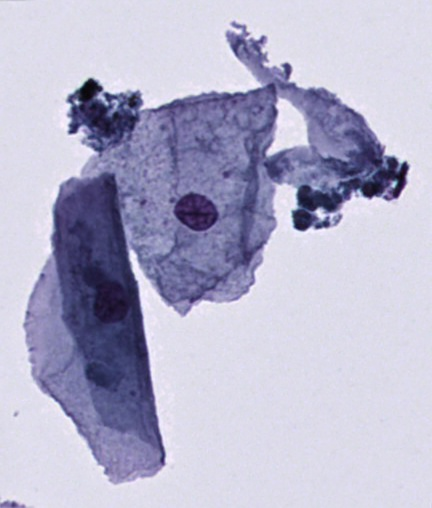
Papanicolaou-stained urine cytology from a healthy person.
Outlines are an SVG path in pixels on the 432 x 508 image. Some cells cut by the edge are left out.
- d="M272 86L230 94L206 92L174 100L165 106L143 110L122 138L90 158L82 168L80 180L87 204L96 213L112 216L120 222L126 242L140 262L142 272L156 288L160 298L179 314L190 312L202 300L232 302L250 289L254 274L261 264L264 244L276 227V180L266 166V150L276 131V90Z": superficial squamous cell
- d="M77 176L62 184L52 210V253L42 267L30 295L24 319V336L30 371L39 389L57 401L72 418L109 480L124 484L157 474L164 465L166 455L156 416L140 302V285L130 262L116 185L107 174Z": superficial squamous cell
2 superficial squamous cells.